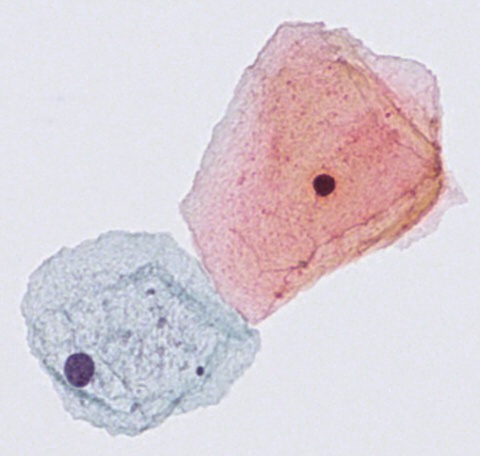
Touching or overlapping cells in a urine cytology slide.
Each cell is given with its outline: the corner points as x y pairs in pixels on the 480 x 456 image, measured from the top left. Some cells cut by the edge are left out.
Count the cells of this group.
Cells identified: 2 superficial squamous cells.
- [420 62 400 56 372 54 356 36 344 28 328 28 322 22 283 22 256 60 243 72 224 118 212 130 210 144 202 156 192 187 180 204 180 215 190 230 192 248 223 301 235 309 242 319 256 326 296 295 316 284 322 276 373 252 394 245 407 246 426 238 435 231 442 213 448 206 457 206 468 200 445 170 442 156 444 112 440 102 440 86 435 75]: superficial squamous epithelial cell
- [114 230 72 248 62 248 36 268 29 278 20 309 28 328 30 352 38 358 48 374 66 412 76 420 94 424 110 435 138 436 158 427 172 414 183 414 196 408 218 404 249 369 257 356 262 338 216 290 206 268 171 235 164 232]: superficial squamous epithelial cell